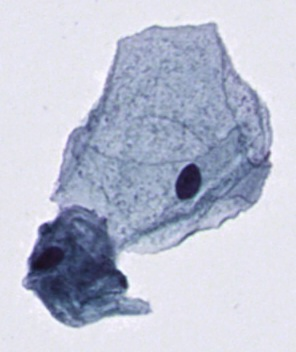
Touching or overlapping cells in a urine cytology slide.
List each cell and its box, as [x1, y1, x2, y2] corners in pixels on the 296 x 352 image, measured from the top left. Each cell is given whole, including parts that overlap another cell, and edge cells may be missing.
- [50, 22, 272, 254]: superficial squamous cell
- [22, 206, 150, 328]: superficial squamous cell
Cells identified: 2 superficial squamous cells.